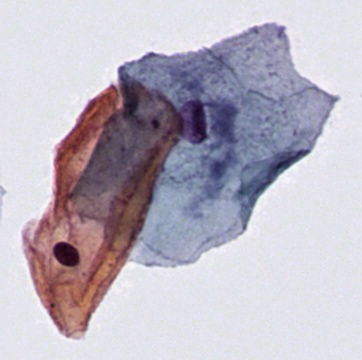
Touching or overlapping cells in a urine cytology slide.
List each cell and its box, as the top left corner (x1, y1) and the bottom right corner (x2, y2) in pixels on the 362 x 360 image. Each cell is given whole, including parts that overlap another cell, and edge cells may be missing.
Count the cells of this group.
Cells identified: 2 superficial squamous cells.
Superficial squamous epithelial cell at x1=69, y1=22, x2=337, y2=266
Superficial squamous epithelial cell at x1=23, y1=70, x2=181, y2=341